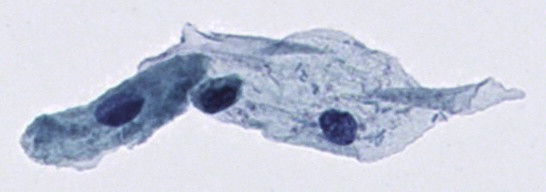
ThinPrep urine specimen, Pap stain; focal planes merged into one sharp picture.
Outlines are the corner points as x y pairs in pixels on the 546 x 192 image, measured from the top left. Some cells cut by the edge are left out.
1. Superficial squamous epithelial cell: [181 36 182 43 199 54 205 61 207 70 213 73 190 88 189 100 194 107 227 122 260 130 273 142 309 146 315 150 349 156 360 162 376 162 398 153 445 116 466 116 503 101 523 97 522 90 508 88 493 78 459 88 423 88 411 80 395 58 381 50 367 48 344 32 327 28 303 30 280 40 220 32 201 32 189 24 183 28]
2. Superficial squamous epithelial cell: [207 60 187 46 177 44 160 56 146 59 137 75 111 88 91 105 35 118 23 132 21 146 37 164 93 170 108 153 124 146 143 144 155 130 182 114 191 102 193 88 207 76]
2 superficial squamous cells.